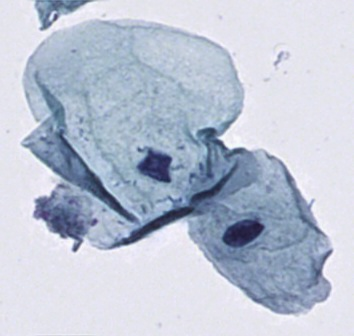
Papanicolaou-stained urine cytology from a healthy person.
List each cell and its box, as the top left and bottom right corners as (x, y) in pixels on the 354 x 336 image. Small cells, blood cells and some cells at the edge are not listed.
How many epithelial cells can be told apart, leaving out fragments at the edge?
In this view: 2 superficial squamous cells.
Superficial squamous cells: (21, 20), (253, 250); (185, 142), (333, 316)